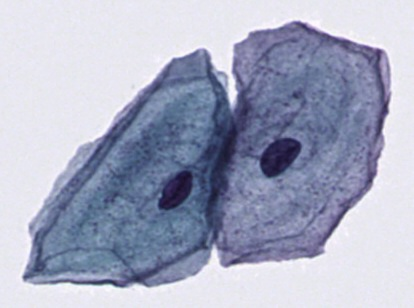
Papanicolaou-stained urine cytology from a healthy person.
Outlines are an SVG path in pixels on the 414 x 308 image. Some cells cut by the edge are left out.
Superficial squamous cell at d="M383 50L337 38L304 22L287 23L273 30H255L234 47L233 74L237 83V99L232 108L228 106L219 113L215 122L211 194L207 204V226L221 266L232 268L241 264L287 262L318 256L342 218L366 195L377 174V162L385 142L383 122L391 100V65Z"
Superficial squamous cell at d="M205 49L200 48L169 62L159 76L116 115L106 135L83 145L75 152L29 226L33 244L29 264L23 272V279L27 284L67 283L119 288L137 284L161 286L185 280L205 266L211 257L215 234L223 219L227 166L233 153L235 123L227 98V77L213 66L211 55Z"
Cells identified: 2 superficial squamous cells.